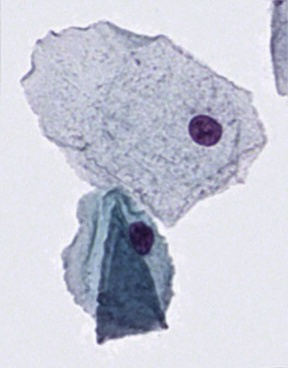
Papanicolaou-stained urine cytology from a healthy person.
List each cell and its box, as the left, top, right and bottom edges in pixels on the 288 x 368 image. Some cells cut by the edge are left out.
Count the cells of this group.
2 superficial squamous cells.
Superficial squamous cells: left=21, top=20, right=268, bottom=226; left=62, top=188, right=176, bottom=344